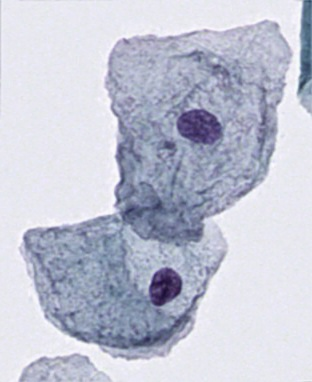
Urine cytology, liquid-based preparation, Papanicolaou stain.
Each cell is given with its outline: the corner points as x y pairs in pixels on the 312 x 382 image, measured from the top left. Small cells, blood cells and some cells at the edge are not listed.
1. Superficial squamous cell: [274 22 260 21 226 31 201 29 173 37 128 37 120 39 111 51 104 83 110 96 110 107 118 118 118 214 124 223 141 237 162 243 190 243 200 237 209 217 230 208 267 177 278 132 276 105 284 95 288 67 294 59 291 48 280 33 280 27]
2. Superficial squamous cell: [120 185 116 189 118 209 116 212 72 225 28 229 22 237 20 251 34 281 42 310 54 327 74 340 94 343 111 357 125 361 143 361 166 356 192 331 200 302 224 261 228 245 219 226 208 220 198 205 188 201 168 203 147 186]
Cells identified: 2 superficial squamous cells.